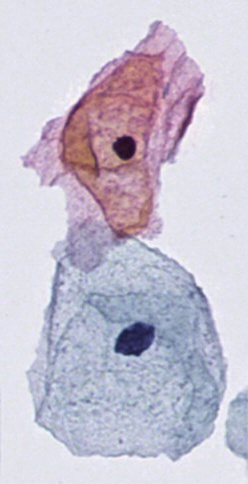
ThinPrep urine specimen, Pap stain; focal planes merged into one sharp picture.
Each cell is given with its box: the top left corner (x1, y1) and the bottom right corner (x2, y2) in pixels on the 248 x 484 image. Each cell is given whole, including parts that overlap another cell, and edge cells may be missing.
Superficial squamous cell at x1=56, y1=21, x2=204, y2=268
Superficial squamous cell at x1=27, y1=222, x2=228, y2=460
Cells identified: 2 superficial squamous cells.